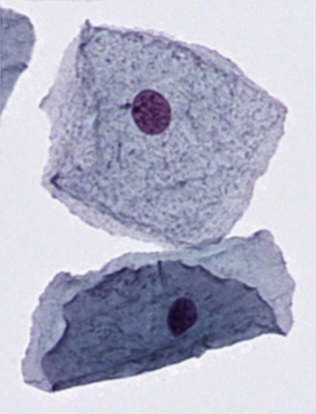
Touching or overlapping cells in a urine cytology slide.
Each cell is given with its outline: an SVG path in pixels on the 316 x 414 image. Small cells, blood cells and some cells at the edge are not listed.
1. Superficial squamous epithelial cell: d="M84 24L77 37L67 46L55 83L40 105L50 120V152L42 177L43 187L84 222L114 235L170 249L213 245L230 233L249 205L256 180L267 169L282 139L286 106L249 80L237 64L202 45L176 41L164 33L148 29H122L92 22Z"
2. Superficial squamous epithelial cell: d="M281 249L271 233L263 229L252 237H230L215 244L186 247L168 253H125L108 261L101 270L84 275H72L67 271L58 273L40 295L32 315L30 341L22 365L26 383L44 391H61L96 381L156 371L181 361L195 359L209 349L228 347L268 333L288 335L294 323L292 297L295 281L286 267Z"
In this view: 2 superficial squamous cells.